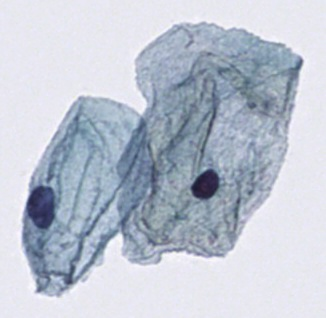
Urine cytology, liquid-based preparation, Papanicolaou stain.
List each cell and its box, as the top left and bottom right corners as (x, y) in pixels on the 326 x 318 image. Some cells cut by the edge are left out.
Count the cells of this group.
2 superficial squamous cells.
Superficial squamous cells: (117, 23), (303, 265); (21, 95), (155, 297)